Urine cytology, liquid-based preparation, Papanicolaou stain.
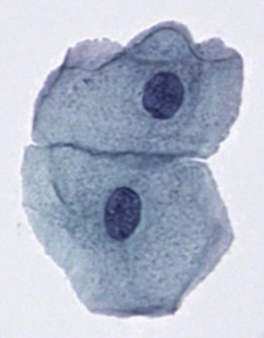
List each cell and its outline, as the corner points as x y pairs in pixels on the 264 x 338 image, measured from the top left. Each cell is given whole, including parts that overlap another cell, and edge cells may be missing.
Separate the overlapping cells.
Cells identified: 2 superficial squamous cells.
- [240 53 226 47 219 39 196 43 188 27 176 21 164 21 144 30 125 47 108 39 91 39 76 43 66 53 62 65 47 76 44 87 36 98 32 140 50 151 78 151 112 157 146 171 155 171 177 159 208 159 214 155 238 119 244 85 244 63]: superficial squamous cell
- [28 145 22 158 22 204 25 213 47 253 68 274 84 307 96 315 167 317 175 314 187 294 216 267 234 240 230 217 220 198 216 181 202 161 182 159 154 151 95 151 66 141]: superficial squamous cell